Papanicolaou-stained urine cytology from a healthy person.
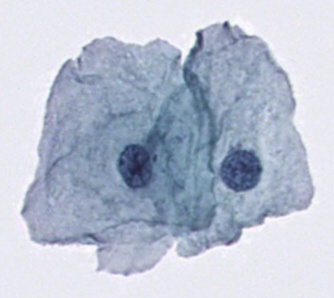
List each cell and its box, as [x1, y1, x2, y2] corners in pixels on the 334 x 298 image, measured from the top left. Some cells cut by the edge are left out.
Superficial squamous epithelial cell at [21, 37, 215, 275]
Superficial squamous epithelial cell at [139, 22, 315, 257]
Cells identified: 2 superficial squamous cells.